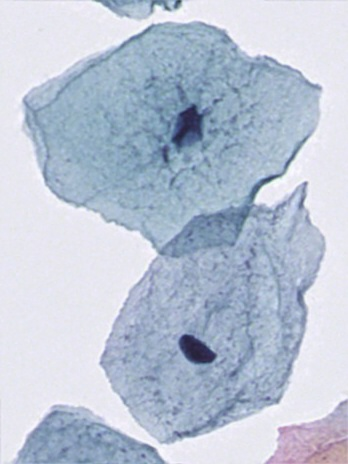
Touching or overlapping cells in a urine cytology slide.
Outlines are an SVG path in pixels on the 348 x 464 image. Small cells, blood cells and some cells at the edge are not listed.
- d="M165 22L146 28L112 50L86 57L68 71L28 92L23 102L24 130L36 150L37 163L46 186L67 204L92 210L107 222L140 231L161 256L186 258L203 250L223 248L233 243L250 216L259 189L286 173L318 125V106L322 91L318 85L297 70L280 64L269 56L249 58L225 31L202 22Z": superficial squamous cell
- d="M306 184L292 192L278 206L250 204L206 212L192 218L152 260L145 275L128 292L108 336L100 365L116 394L128 406L132 418L158 443L173 444L182 438L208 434L234 420L248 418L276 405L284 396L306 332L308 308L304 296L318 277L326 250L324 236L308 218Z": superficial squamous cell
2 superficial squamous cells.